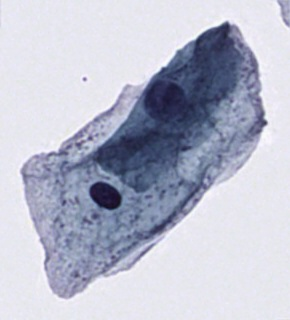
Papanicolaou-stained urine cytology from a healthy person.
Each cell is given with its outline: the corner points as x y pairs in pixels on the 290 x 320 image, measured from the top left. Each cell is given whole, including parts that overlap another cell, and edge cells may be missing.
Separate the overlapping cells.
2 superficial squamous cells.
Superficial squamous epithelial cell at [235 24 226 22 203 33 181 48 173 60 152 77 125 122 96 154 97 161 103 168 125 182 129 188 148 192 168 181 177 172 185 154 206 149 233 121 239 120 246 126 253 126 253 103 259 96 259 69 255 54 245 44 243 35]
Superficial squamous epithelial cell at [234 22 222 23 194 39 170 60 128 84 106 110 54 150 24 162 23 193 41 239 42 271 47 283 61 300 77 296 93 282 108 276 120 276 131 269 179 226 207 189 234 174 256 148 263 129 260 66 249 39 243 36]